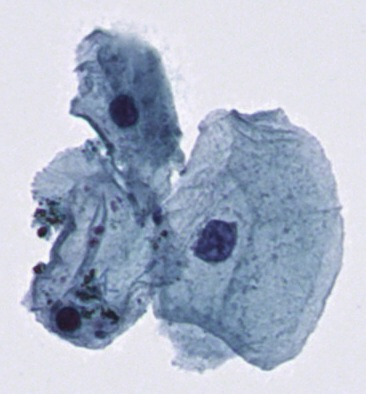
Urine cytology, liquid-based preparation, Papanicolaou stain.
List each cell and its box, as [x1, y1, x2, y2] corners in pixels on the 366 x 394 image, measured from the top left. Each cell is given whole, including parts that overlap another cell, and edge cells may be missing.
- [69, 29, 185, 198]: superficial squamous epithelial cell
- [22, 141, 185, 349]: superficial squamous epithelial cell
- [147, 109, 345, 371]: superficial squamous epithelial cell
In this view: 3 superficial squamous cells.